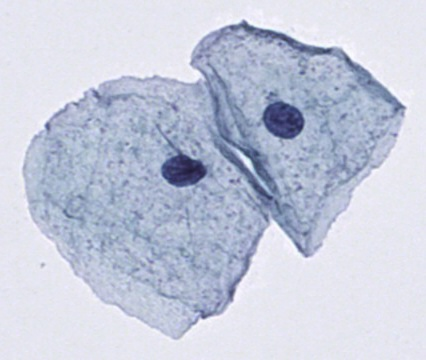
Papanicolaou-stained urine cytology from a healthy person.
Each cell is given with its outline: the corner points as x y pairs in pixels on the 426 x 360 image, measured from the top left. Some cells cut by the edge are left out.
Superficial squamous cell at [219 28 202 39 191 54 191 65 202 75 207 94 213 102 217 134 226 149 242 153 257 174 259 204 282 227 298 251 305 256 313 256 321 247 332 221 349 206 353 190 389 156 403 124 405 110 385 86 339 48 303 44 281 33 250 26 245 22]
Superficial squamous cell at [125 76 109 80 89 90 83 98 60 109 33 138 23 163 25 192 30 214 41 232 55 242 61 256 100 299 143 320 167 336 181 338 195 322 226 311 232 302 237 285 248 272 258 242 269 226 275 207 275 195 265 182 249 172 231 136 231 108 212 81 207 78 184 82 163 76]
2 superficial squamous cells.